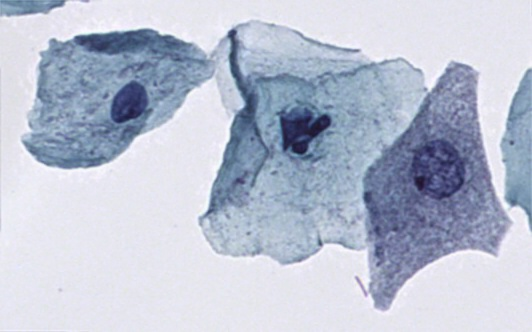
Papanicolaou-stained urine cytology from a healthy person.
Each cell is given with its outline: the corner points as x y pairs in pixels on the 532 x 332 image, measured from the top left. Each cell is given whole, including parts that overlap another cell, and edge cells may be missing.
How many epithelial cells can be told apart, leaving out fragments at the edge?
In this view: 3 superficial squamous cells.
Superficial squamous cell at [214 62 196 45 176 37 164 36 148 28 78 36 67 42 52 40 38 65 38 90 34 106 28 115 30 130 23 136 22 142 30 154 46 166 93 168 102 165 127 149 138 134 168 122 191 90 211 79 216 71]
Superficial squamous cell at [236 26 223 37 210 57 220 97 232 110 234 117 220 170 212 186 210 206 200 218 200 228 206 240 215 251 224 256 264 254 282 264 304 261 317 253 324 244 340 244 352 250 366 248 390 225 394 216 397 190 412 154 410 133 422 112 428 93 425 77 418 68 403 58 371 62 357 49 319 43 291 28 258 20]
Superficial squamous cell at [460 62 453 62 446 68 407 129 366 170 362 193 366 208 366 234 370 258 370 295 374 306 382 312 390 308 401 285 420 268 458 250 479 250 494 256 499 252 501 242 510 229 510 218 502 209 490 177 488 158 480 132 478 73 474 68]